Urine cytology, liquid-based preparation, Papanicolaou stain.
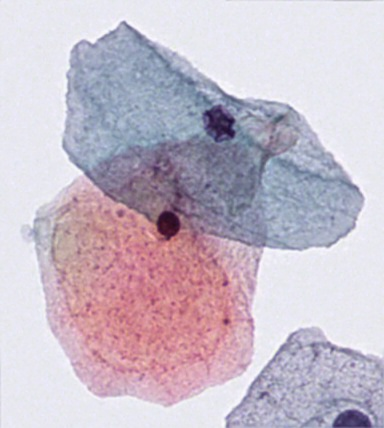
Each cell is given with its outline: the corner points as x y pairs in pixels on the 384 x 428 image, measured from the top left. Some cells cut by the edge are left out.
- [70 54 66 126 62 136 62 148 70 160 100 190 148 215 161 230 168 230 173 220 184 220 198 230 251 246 269 246 278 250 307 250 335 244 356 225 356 218 364 204 363 194 348 172 325 149 308 122 286 103 272 100 239 100 230 97 188 61 144 37 128 22 122 22 112 32 94 42 78 43]: superficial squamous cell
- [250 139 241 134 216 136 200 132 188 138 166 138 150 146 128 147 92 164 36 212 32 234 46 297 48 324 52 334 62 344 76 376 92 394 103 398 133 396 162 406 174 406 209 386 218 386 240 376 252 364 252 301 256 291 258 266 266 246 264 216 259 204 260 172 266 154]: superficial squamous cell
Cells identified: 2 superficial squamous cells.